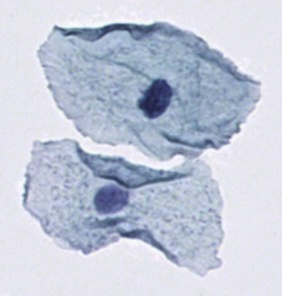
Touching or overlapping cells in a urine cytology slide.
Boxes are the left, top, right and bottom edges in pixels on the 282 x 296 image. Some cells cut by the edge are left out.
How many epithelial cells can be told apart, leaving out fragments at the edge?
2 superficial squamous cells.
Superficial squamous cell at left=37, top=22, right=261, bottom=162
Superficial squamous cell at left=23, top=138, right=223, bottom=276